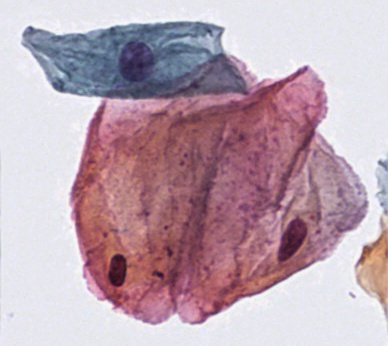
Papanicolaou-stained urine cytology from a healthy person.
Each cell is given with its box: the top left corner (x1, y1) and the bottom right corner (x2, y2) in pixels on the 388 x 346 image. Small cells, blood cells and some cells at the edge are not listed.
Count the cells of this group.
3 superficial squamous cells.
Superficial squamous cells: x1=22, y1=21, x2=237, y2=99; x1=69, y1=42, x2=328, y2=327; x1=136, y1=85, x2=368, y2=325